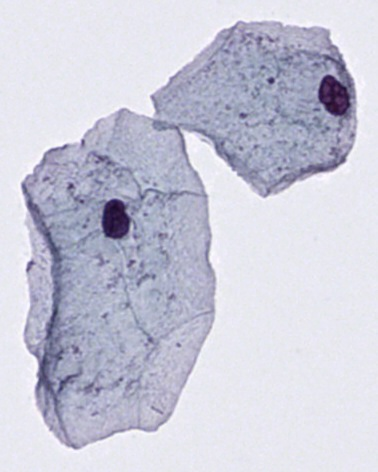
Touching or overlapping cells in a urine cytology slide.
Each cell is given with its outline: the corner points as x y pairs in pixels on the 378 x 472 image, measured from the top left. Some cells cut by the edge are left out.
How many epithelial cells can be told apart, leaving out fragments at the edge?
2 superficial squamous cells.
- [240 22 216 35 195 60 180 69 163 88 153 94 155 123 163 128 180 128 205 138 213 144 219 158 229 164 261 196 274 196 295 182 330 172 345 162 357 135 357 92 345 60 324 28 283 26 271 20]: superficial squamous cell
- [131 110 119 110 99 120 79 144 67 144 47 151 22 185 27 207 27 228 33 247 31 260 27 265 31 307 23 340 27 350 39 362 35 404 49 430 68 448 83 448 95 440 125 430 151 432 162 427 177 406 183 386 192 372 215 318 215 272 209 260 209 200 200 176 188 160 185 136 173 125 151 120]: superficial squamous cell